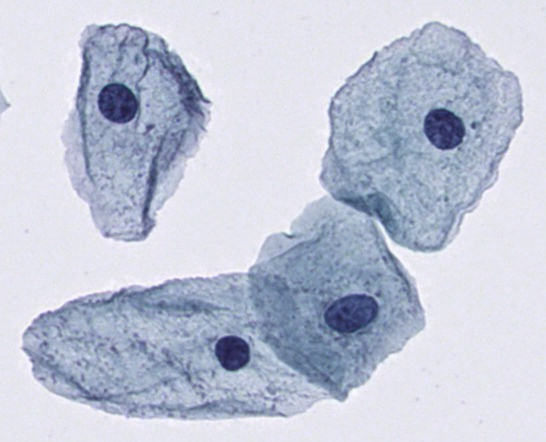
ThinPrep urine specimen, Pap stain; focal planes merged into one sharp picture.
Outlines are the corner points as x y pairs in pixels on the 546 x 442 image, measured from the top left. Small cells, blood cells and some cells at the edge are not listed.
- [91 25 84 30 79 41 83 57 75 105 67 117 61 135 65 145 65 163 73 189 90 207 91 217 99 233 116 241 143 241 155 227 156 212 175 193 188 161 197 152 207 129 211 107 199 85 186 71 182 60 159 35 152 35 133 25]: superficial squamous cell
- [436 21 425 24 409 36 396 40 377 52 343 83 329 105 331 134 319 175 320 184 334 198 375 217 383 223 385 231 396 244 420 253 436 253 454 240 460 230 462 218 477 209 482 195 499 177 499 165 523 120 523 96 518 79 492 61 465 33]: superficial squamous cell
- [380 195 358 195 348 199 323 197 313 201 291 223 289 232 275 233 266 239 256 263 247 274 249 298 255 311 259 334 280 361 321 386 328 396 338 401 343 401 355 387 368 382 377 365 385 357 401 350 413 335 425 327 425 311 421 306 415 281 388 247 377 223 389 211 388 203]: superficial squamous cell
- [349 392 342 361 328 333 317 319 301 312 289 285 265 265 254 265 245 273 227 273 215 277 183 277 170 279 153 287 130 285 117 291 100 291 78 297 55 311 40 314 27 327 21 341 23 351 32 359 34 378 61 397 86 403 106 413 137 419 201 421 239 417 293 417 307 411 326 397 343 401]: superficial squamous cell
4 superficial squamous cells.